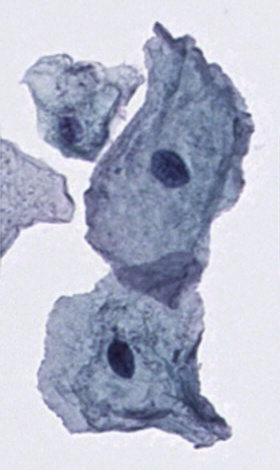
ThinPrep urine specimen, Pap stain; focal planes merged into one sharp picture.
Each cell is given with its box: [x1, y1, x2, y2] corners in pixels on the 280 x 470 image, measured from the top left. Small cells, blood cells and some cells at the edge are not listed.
Superficial squamous epithelial cell at [24, 53, 142, 161]
Superficial squamous epithelial cell at [84, 35, 254, 307]
Superficial squamous epithelial cell at [38, 255, 232, 449]
Cells identified: 3 superficial squamous cells.